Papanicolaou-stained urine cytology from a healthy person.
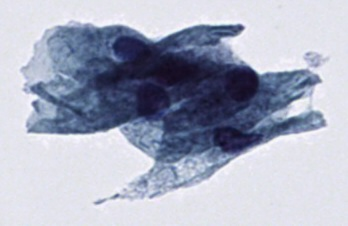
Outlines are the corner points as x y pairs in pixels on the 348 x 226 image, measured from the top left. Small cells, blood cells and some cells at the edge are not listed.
Superficial squamous cell at [259 90 259 77 254 67 235 56 233 47 219 44 220 41 242 34 246 28 240 24 190 27 128 63 116 64 108 59 101 59 86 64 76 72 76 79 82 85 130 93 138 97 144 103 150 127 160 130 188 130 230 119 248 108]
Superficial squamous cell at [24 123 28 131 40 135 89 137 107 134 127 122 167 109 189 96 198 84 230 69 232 65 194 54 168 52 155 46 149 37 127 25 96 27 68 21 61 26 48 28 43 37 34 43 34 54 20 68 25 81 24 93 37 95 36 101 30 105 31 114]
Superficial squamous cell at [75 67 75 75 79 81 108 102 115 113 116 123 128 140 158 158 169 160 180 159 242 133 279 107 308 96 320 82 319 75 310 70 261 72 251 64 221 64 204 55 188 51 123 65 114 64 107 57 97 56 89 60 86 66]
Superficial squamous cell at [329 124 324 121 324 115 319 108 285 119 291 105 286 102 288 94 284 91 268 90 257 84 242 82 211 85 185 99 178 112 165 118 154 165 123 189 96 200 93 205 115 200 155 200 177 190 203 185 238 156 279 137 323 129]
In this view: 4 superficial squamous cells.